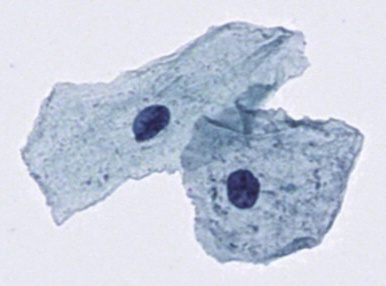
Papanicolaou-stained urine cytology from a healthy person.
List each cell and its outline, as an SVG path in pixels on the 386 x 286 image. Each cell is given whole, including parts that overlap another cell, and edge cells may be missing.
Superficial squamous epithelial cell at d="M304 35L299 31L282 27H261L243 21L213 26L199 39L189 42L173 54L154 59L139 69L125 71L109 83H61L55 86L43 102L21 152V159L44 193L53 221L59 225L65 223L75 212L100 202L125 179H142L153 173L195 171L231 152L247 139L255 115L288 80L299 76L308 67Z"
Superficial squamous epithelial cell at d="M241 101L208 113L197 121L181 155V182L195 207V235L198 243L211 257L220 263L245 261L255 265H267L279 257L313 249L322 242L343 204L349 175L357 163L365 140L359 130L337 119H294L280 107H255L247 101Z"
2 superficial squamous cells.